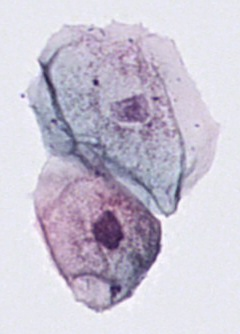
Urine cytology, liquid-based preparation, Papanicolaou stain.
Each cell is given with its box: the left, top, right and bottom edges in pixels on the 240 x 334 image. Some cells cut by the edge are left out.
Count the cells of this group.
2 superficial squamous cells.
Superficial squamous cells: left=26, top=21, right=220, bottom=217; left=34, top=143, right=162, bottom=313